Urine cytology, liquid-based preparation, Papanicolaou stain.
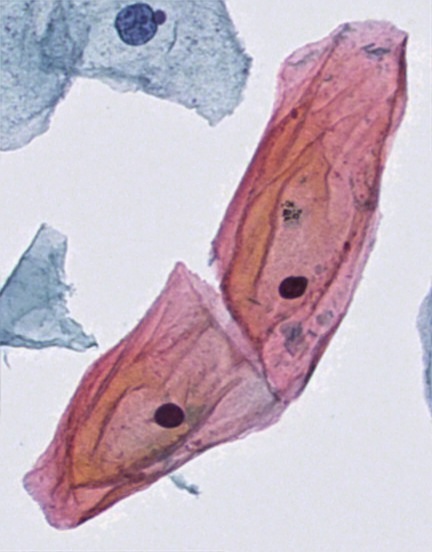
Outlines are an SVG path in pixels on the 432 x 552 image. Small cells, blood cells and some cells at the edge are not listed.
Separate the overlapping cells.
3 superficial squamous cells.
1. Superficial squamous cell: d="M252 68L250 54L240 40L222 0H172L125 4L60 2L49 11L34 43L40 64L48 72L71 78H94L118 92L142 90L150 96L186 106L212 124L222 122L240 106Z"
2. Superficial squamous cell: d="M385 20H361L340 24L327 37L300 47L280 64L270 120L263 130L251 163L230 204L226 206L217 234L210 244L206 262L216 276L222 301L245 340L254 348L267 384L285 402H292L299 397L316 370L332 337L350 310L354 292L361 282L364 268L376 243L380 224V182L396 132L406 114L408 102V38L403 30Z"
3. Superficial squamous cell: d="M182 262L173 266L165 286L140 322L120 342L99 355L86 368L58 421L53 440L22 480L24 490L37 502L49 524L58 530H71L82 522L93 519L120 500L150 488L159 479L170 475L210 448L270 428L277 423L288 406V400L273 389L264 374L259 331L233 311L204 278Z"